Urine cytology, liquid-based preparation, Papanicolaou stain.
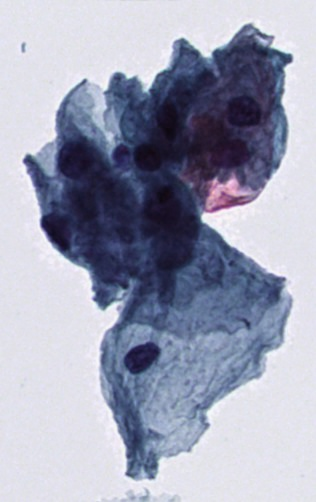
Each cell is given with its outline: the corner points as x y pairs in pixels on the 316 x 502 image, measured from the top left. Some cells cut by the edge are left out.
1. Superficial squamous cell: [252 25 241 28 229 44 212 55 210 60 218 75 217 86 212 92 200 97 186 124 186 159 182 176 196 190 203 208 208 213 252 203 278 169 288 144 288 123 282 106 284 71 292 60 292 54 270 47 269 38]
2. Superficial squamous cell: [200 221 161 225 153 230 150 236 152 266 122 301 120 319 104 333 100 344 100 387 104 401 114 415 124 440 126 475 131 479 153 479 158 473 158 463 162 457 184 453 190 449 210 425 206 415 209 408 246 382 262 376 266 369 267 355 284 341 284 325 292 309 292 298 287 290 286 279 262 269 258 263 230 246 218 233]
Cells identified: 2 superficial squamous cells.